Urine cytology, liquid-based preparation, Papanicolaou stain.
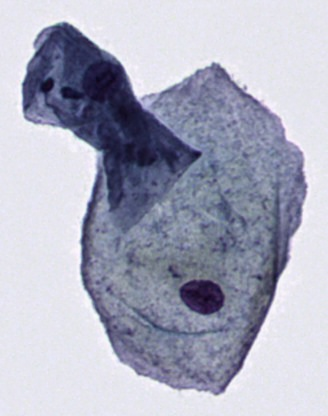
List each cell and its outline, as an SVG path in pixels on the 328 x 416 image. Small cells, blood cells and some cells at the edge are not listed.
Superficial squamous cell at d="M44 28L36 36L34 54L26 66V76L22 82V113L34 124L69 129L96 149L114 155L133 174L152 187L153 194L146 205L137 208L120 202L123 209L135 214L141 213L169 193L180 174L196 159V150L175 137L139 105L132 94L128 76L114 56L100 50L68 22Z"
Superficial squamous cell at d="M212 64L196 71L174 87L143 98L131 107L121 104L112 106L122 134L119 139L98 152L96 176L80 238V280L91 296L112 348L123 363L140 375L173 388H192L210 394H222L242 368L268 314L276 282L288 264L290 240L302 220V207L308 184L304 178L302 150L287 140L282 120L260 101L244 92L223 67Z"
2 superficial squamous cells.